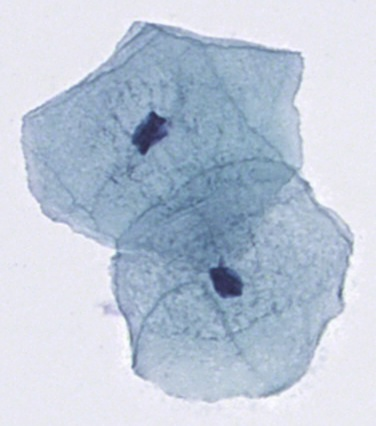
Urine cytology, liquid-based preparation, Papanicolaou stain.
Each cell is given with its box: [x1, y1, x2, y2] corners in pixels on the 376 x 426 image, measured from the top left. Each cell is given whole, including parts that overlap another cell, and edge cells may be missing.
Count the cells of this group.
In this view: 2 superficial squamous cells.
1. Superficial squamous cell: [22, 21, 304, 269]
2. Superficial squamous cell: [108, 158, 354, 401]